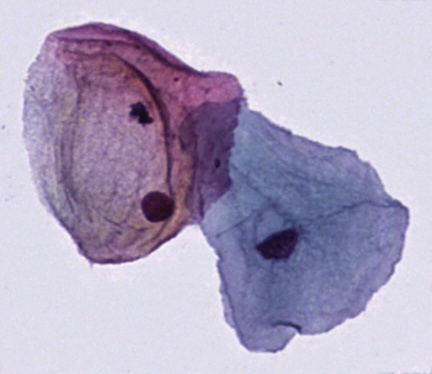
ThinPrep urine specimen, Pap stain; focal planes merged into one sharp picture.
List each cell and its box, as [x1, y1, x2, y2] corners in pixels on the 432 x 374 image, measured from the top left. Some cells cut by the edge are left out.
Superficial squamous cells: [22, 23, 246, 265]; [178, 100, 410, 351]
2 superficial squamous cells.